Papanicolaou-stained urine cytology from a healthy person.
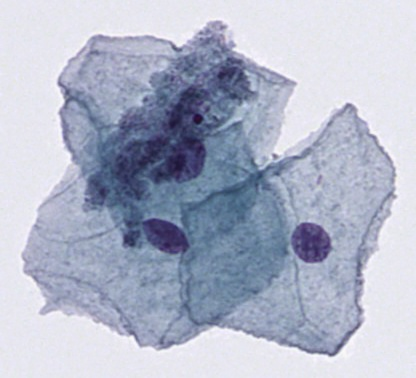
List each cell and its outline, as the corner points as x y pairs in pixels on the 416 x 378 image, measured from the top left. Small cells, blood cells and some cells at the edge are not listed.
- [97 35 71 60 63 74 64 101 60 109 60 122 64 143 74 163 38 210 38 217 22 254 24 273 42 289 46 300 46 312 61 311 66 315 90 317 121 335 134 337 144 347 163 351 188 342 205 329 229 324 237 311 261 296 285 272 292 261 286 215 275 193 264 183 262 169 270 159 280 134 282 113 293 93 294 81 256 65 232 49 222 49 207 43 197 43 179 49 156 37]: superficial squamous cell
- [356 107 338 107 317 132 291 148 284 157 272 161 254 177 216 191 206 199 189 204 182 211 181 226 186 237 180 261 182 301 188 315 200 327 225 327 266 339 282 347 292 347 327 357 338 355 350 337 359 330 364 322 364 269 378 250 380 230 390 216 396 193 396 171 393 161 379 140 372 135]: superficial squamous cell
2 superficial squamous cells.